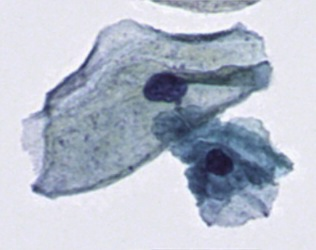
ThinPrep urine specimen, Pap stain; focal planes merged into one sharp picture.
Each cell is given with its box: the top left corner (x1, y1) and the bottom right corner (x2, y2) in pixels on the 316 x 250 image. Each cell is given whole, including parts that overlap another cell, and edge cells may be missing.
Superficial squamous cell at x1=22, y1=19, x2=272, y2=199
Superficial squamous cell at x1=151, y1=106, x2=294, y2=227
2 superficial squamous cells.